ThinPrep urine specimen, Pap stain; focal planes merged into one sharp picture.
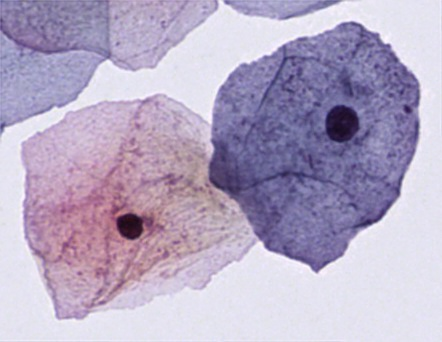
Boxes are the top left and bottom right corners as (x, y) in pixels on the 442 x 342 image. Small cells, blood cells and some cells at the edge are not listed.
Superficial squamous cells: (209, 21), (421, 271); (21, 93), (269, 319)
2 superficial squamous cells.